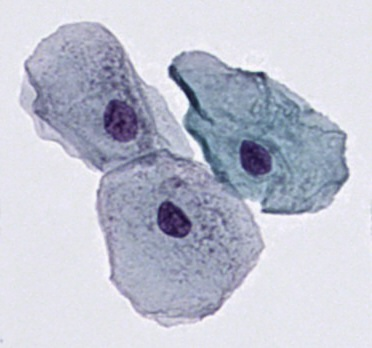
Urine cytology, liquid-based preparation, Papanicolaou stain.
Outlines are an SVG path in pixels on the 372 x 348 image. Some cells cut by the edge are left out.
1. Superficial squamous epithelial cell: d="M25 62L20 106L32 118L37 134L44 140L58 143L70 156L84 161L91 169L106 174H120L154 168L165 160L189 158L190 144L170 114L166 102L158 92L141 81L115 35L95 22L62 25L39 43Z"
2. Superficial squamous epithelial cell: d="M173 60L168 75L190 103L182 126L199 145L203 158L214 174L236 196L256 202L262 211L269 214H307L323 210L332 204L334 196L346 184L350 174L344 159L347 137L341 127L315 111L302 97L263 72L230 68L216 57L199 50L184 52Z"
3. Superficial squamous epithelial cell: d="M158 152L124 168L105 173L98 186L96 214L108 252L111 283L126 296L138 314L165 328L198 322L214 314L256 266L264 249V238L250 206L220 176L195 160L169 152Z"
3 superficial squamous cells.